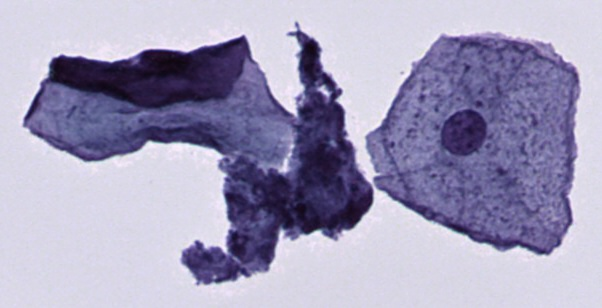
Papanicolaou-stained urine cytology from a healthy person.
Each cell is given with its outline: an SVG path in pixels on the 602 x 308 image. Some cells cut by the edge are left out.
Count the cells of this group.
Cells identified: 2 superficial squamous cells.
1. Superficial squamous epithelial cell: d="M301 129L300 121L273 97L261 66L251 56L249 42L245 36L223 44L197 48L192 52L147 50L137 57L110 63L74 56H57L49 62L47 77L39 87L23 122L35 136L53 148L69 152L88 162L123 156L137 151L149 142L195 144L207 146L228 156H247L266 170H279Z"
2. Superficial squamous epithelial cell: d="M443 34L414 65L411 76L399 88L385 120L365 140L375 170L373 184L423 218L459 232L473 241L488 244L503 252L526 248L536 254H551L561 244L573 220L569 194L577 158L575 113L581 91L577 68L562 60L554 48L545 42L510 38L497 32L468 36Z"